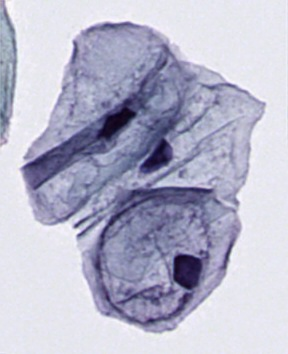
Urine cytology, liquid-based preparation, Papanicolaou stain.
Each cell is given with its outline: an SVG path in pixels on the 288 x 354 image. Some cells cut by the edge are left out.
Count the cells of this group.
In this view: 3 superficial squamous cells.
Superficial squamous cell at d="M149 23L103 19L77 29L70 40V57L61 80L60 91L43 129L22 162L26 186L32 200L50 221L72 230L91 228L110 219L117 212L148 164V159L175 123L191 91L195 69L189 57L163 32Z"
Superficial squamous cell at d="M266 105L242 88L226 82L216 71L186 62L173 48L170 57L161 66L143 77L114 107L41 156L27 161L21 175L26 183L34 216L44 225H54L69 219L76 230L78 245L84 252L103 243H122L142 262L151 263L167 254L182 233L217 214L238 209L236 195L247 179L250 167V135L265 113Z"
Superficial squamous cell at d="M234 200L224 199L206 189L182 187L138 189L122 193L109 219L101 228L78 234V245L82 249V271L100 313L149 333H167L181 324L226 277L230 251L242 233L238 205Z"